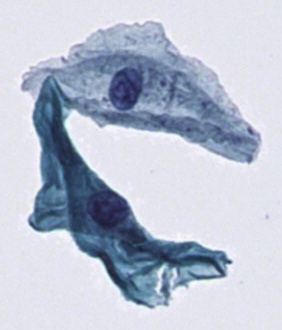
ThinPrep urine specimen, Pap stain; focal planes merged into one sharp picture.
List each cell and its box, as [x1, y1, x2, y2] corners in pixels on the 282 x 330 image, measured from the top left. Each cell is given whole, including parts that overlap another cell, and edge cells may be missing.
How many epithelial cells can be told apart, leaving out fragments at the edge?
In this view: 2 superficial squamous cells.
- [23, 21, 261, 163]: superficial squamous epithelial cell
- [29, 82, 231, 307]: superficial squamous epithelial cell